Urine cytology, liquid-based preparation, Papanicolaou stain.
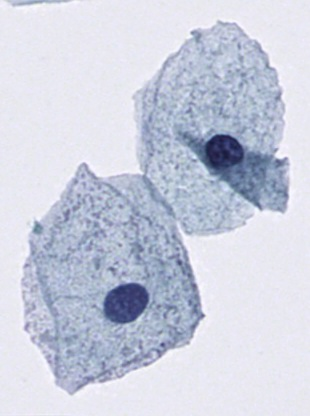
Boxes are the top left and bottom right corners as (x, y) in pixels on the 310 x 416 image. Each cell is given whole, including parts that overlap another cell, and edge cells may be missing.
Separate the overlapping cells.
In this view: 2 superficial squamous cells.
Superficial squamous cells: (133, 22), (289, 236); (21, 164), (204, 394)